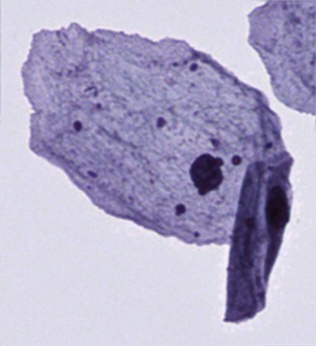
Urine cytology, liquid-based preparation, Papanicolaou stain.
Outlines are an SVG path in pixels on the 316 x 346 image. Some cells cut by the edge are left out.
1. Superficial squamous cell: d="M37 32L32 39L30 54L20 71L26 98L32 106L28 145L36 155L60 167L78 189H82L97 206L114 217L136 221L151 231L176 237L192 245L233 243L257 226L266 195L274 184L288 176L292 167V157L282 142L280 118L272 111L262 91L242 82L214 58L194 50L179 39L170 37L151 41L140 35H128L111 29L87 31L77 23L60 31L44 29Z"
2. Superficial squamous cell: d="M290 155L257 164L251 168L242 182L226 277L224 317L230 323L246 322L261 312L266 305L270 273L292 217L294 192L288 179L292 166Z"
2 superficial squamous cells.